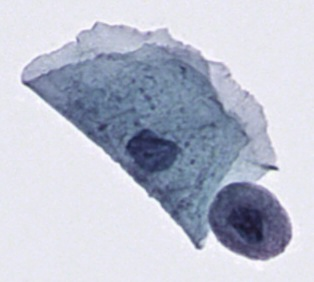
Urine cytology, liquid-based preparation, Papanicolaou stain.
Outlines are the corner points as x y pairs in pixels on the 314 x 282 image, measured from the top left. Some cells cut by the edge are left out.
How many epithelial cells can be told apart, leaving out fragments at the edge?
1 superficial squamous cell and 1 urothelial cell.
1. Superficial squamous cell: [29 63 22 71 22 84 38 93 51 109 102 148 143 185 146 194 157 199 177 219 180 232 187 233 199 250 206 246 209 231 229 204 248 186 278 165 264 109 240 85 228 65 205 59 198 49 175 40 167 30 141 33 126 26 97 23 91 30 85 30 67 48 45 54]
2. Urothelial cell: [222 188 209 207 209 228 219 243 231 252 255 261 268 261 282 254 293 237 293 225 277 197 270 190 251 183 230 183]